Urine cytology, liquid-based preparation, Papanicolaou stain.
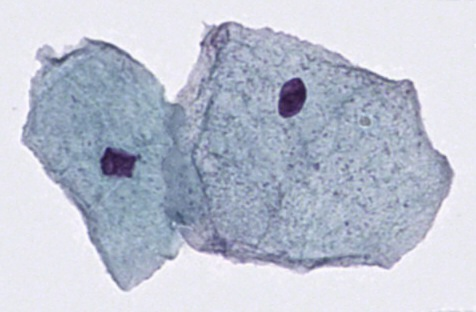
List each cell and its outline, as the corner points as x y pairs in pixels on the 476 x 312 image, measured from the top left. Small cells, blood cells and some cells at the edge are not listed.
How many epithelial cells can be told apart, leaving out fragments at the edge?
In this view: 2 superficial squamous cells.
1. Superficial squamous cell: [212 27 202 38 200 56 190 77 172 102 166 102 164 107 164 122 172 141 162 162 164 206 181 238 194 249 206 254 216 254 236 264 276 264 301 274 317 268 392 268 428 234 438 208 454 180 451 164 433 148 424 130 414 84 409 80 384 78 376 72 357 67 332 50 269 28 247 28 233 21]
2. Superficial squamous cell: [83 38 68 53 44 64 35 73 28 92 30 109 22 128 22 143 40 160 49 179 61 186 72 204 80 210 90 240 114 282 124 290 132 290 151 277 162 264 178 256 182 246 183 229 199 220 208 199 188 140 188 124 183 110 178 104 167 100 163 86 144 64 114 44 94 38]